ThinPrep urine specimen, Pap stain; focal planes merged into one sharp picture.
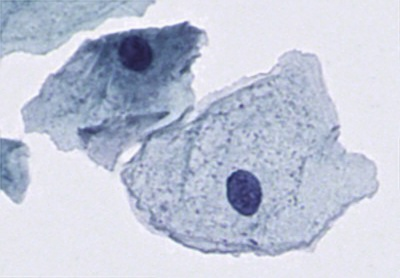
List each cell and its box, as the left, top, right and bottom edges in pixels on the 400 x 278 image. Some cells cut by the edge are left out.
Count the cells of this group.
In this view: 2 superficial squamous cells.
Superficial squamous cells: left=22, top=23, right=208, bottom=169; left=120, top=51, right=378, bottom=255